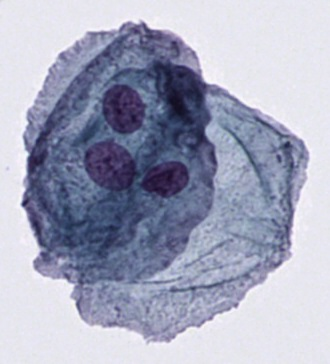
Papanicolaou-stained urine cytology from a healthy person.
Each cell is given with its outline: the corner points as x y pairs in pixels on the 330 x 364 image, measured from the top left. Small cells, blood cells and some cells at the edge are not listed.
Superficial squamous epithelial cell at [138 22 129 22 115 32 89 32 63 52 49 71 39 98 27 114 27 128 23 136 29 157 21 204 27 212 39 246 43 252 75 259 96 278 124 278 140 260 149 262 155 270 164 268 189 242 213 201 213 150 207 139 207 127 211 116 205 103 205 86 199 74 196 55 180 38 168 30 150 29]
Superficial squamous epithelial cell at [305 144 283 125 263 112 245 105 226 89 201 85 199 99 203 115 190 119 168 111 138 150 135 180 126 189 109 194 94 205 66 253 50 253 61 258 63 277 74 284 71 299 79 316 92 326 127 328 151 342 169 342 188 329 203 325 211 318 234 308 253 286 261 283 274 269 291 258 293 214 297 198 307 180 309 154]
2 superficial squamous cells.